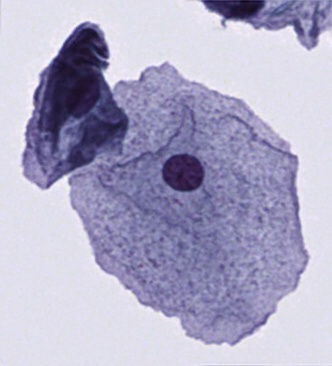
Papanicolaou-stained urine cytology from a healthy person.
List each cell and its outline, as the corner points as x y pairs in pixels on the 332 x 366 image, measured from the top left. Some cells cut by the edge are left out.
- [92 23 84 23 74 31 58 57 40 73 40 83 34 92 34 109 26 125 22 172 27 180 44 189 66 173 89 163 100 150 118 145 128 128 124 110 114 99 102 76 108 49 102 31]: superficial squamous epithelial cell
- [148 67 138 81 122 81 116 84 110 93 110 99 93 110 85 120 82 136 72 158 72 172 68 177 70 205 82 219 97 263 140 302 165 315 178 318 186 335 210 345 234 345 264 325 280 299 295 289 302 271 310 261 310 255 304 247 298 217 298 160 285 140 240 99 222 95 200 83 184 79 170 63]: superficial squamous epithelial cell
2 superficial squamous cells.